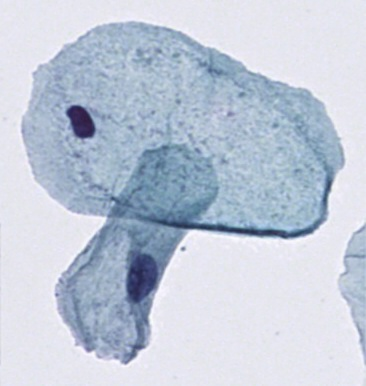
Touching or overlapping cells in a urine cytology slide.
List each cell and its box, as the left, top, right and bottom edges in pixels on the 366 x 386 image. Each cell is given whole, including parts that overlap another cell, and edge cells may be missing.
Superficial squamous cells: left=23, top=21, right=345, bottom=239; left=55, top=143, right=217, bottom=363
In this view: 2 superficial squamous cells.